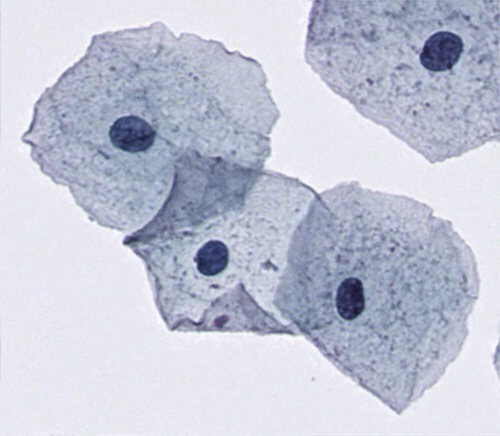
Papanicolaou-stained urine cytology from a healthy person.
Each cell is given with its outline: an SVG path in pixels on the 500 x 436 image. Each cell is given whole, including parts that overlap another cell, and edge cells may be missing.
- d="M160 22L143 28H128L95 35L88 52L36 100L33 120L22 136V142L29 146L33 160L45 175L58 184L68 186L77 205L95 223L122 231L128 240L137 236L161 237L194 226L206 218L236 212L242 208L272 154L270 134L279 116L268 91L262 66L242 53L231 52L214 40H202L194 34L174 36Z": superficial squamous cell
- d="M182 154L173 188L163 207L144 227L124 237L125 246L138 254L145 264L154 302L165 325L174 332L303 334L310 326L328 318L334 309V293L338 283V267L332 255L338 236V223L323 196L302 180L274 170L246 166L200 152Z": superficial squamous cell
- d="M342 182L316 196L306 216L292 232L282 278L274 291V306L276 311L297 332L304 334L338 370L394 411L404 412L436 384L461 350L468 335V317L480 293L476 259L452 224L434 216L424 202L368 190L358 182Z": superficial squamous cell
In this view: 3 superficial squamous cells.